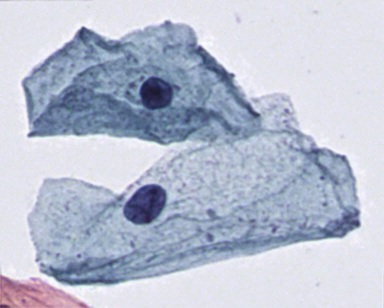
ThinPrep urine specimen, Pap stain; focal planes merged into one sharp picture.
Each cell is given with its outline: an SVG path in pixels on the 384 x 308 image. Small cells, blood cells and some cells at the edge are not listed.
Superficial squamous epithelial cell at d="M262 122L251 100L234 76L198 45L194 30L186 24L162 22L116 40L102 38L88 28H82L67 45L40 62L22 83L26 94L30 136L105 134L118 138H140L158 144H177L186 140L212 142L222 138H248L262 129Z"
Superficial squamous epithelial cell at d="M356 178L346 157L338 152L320 148L312 138L301 132L290 98L277 92L252 98L242 108L229 114L214 110L200 112L190 128L188 141L168 151L121 193L76 178H46L40 186L38 200L28 214V226L36 251L38 270L66 286H115L128 280L155 278L178 270L198 268L210 262L266 252L288 244L344 237L357 229L362 222Z"
2 superficial squamous cells.